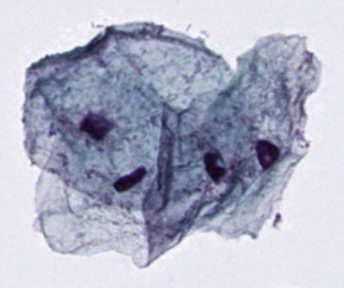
Urine cytology, liquid-based preparation, Papanicolaou stain.
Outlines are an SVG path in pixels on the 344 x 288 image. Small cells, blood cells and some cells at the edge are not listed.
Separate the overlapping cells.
In this view: 3 superficial squamous cells.
Superficial squamous epithelial cell at d="M301 34H269L239 55L234 78L228 87L204 109L177 118L162 166L160 190L148 207L150 221L162 214L178 212L184 219L186 232L200 230L226 238H254L282 200L292 174L310 150L306 133V100L319 86L322 62L309 51Z"
Superficial squamous epithelial cell at d="M132 22L112 26L78 49L46 56L34 64L27 72L24 82L22 122L24 150L42 170L34 192L36 228L48 246L58 254L77 256L120 252L130 256L136 265L144 268L176 245L189 232L191 213L188 201L191 191L183 186L181 175L184 171H189L195 183L203 180L202 162L214 152V136L219 132L238 130L242 125V111L232 68L204 41L150 22Z"
Superficial squamous epithelial cell at d="M236 74L231 83L204 108L177 112L171 116L168 123V138L160 159L158 180L144 204L146 243L143 250L134 256L136 265L142 268L148 266L154 258L173 248L192 230L216 232L222 218L244 194L249 181L255 176L252 150L256 140V119L246 88Z"